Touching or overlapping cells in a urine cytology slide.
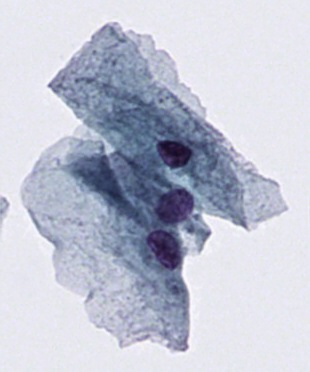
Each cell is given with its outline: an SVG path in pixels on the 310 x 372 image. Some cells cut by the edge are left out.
Superficial squamous cell at d="M49 84L77 118L112 148L115 158L113 175L118 194L155 225L183 228L196 217L207 214L231 220L246 230H253L263 220L285 212L286 203L283 202L277 182L263 176L234 149L220 131L207 122L202 104L179 80L169 54L158 48L149 35L127 32L119 23L111 22L94 33Z"
Superficial squamous cell at d="M55 142L41 154L34 170L21 184V200L40 234L55 245L53 264L56 280L63 288L83 298L85 312L91 322L111 332L121 347L126 348L141 342H159L173 352H185L189 346V292L183 282V264L187 255L197 254L210 235L209 226L205 223L190 186L173 172L161 152L153 148L111 152L100 135L86 128Z"
Cells identified: 2 superficial squamous cells.